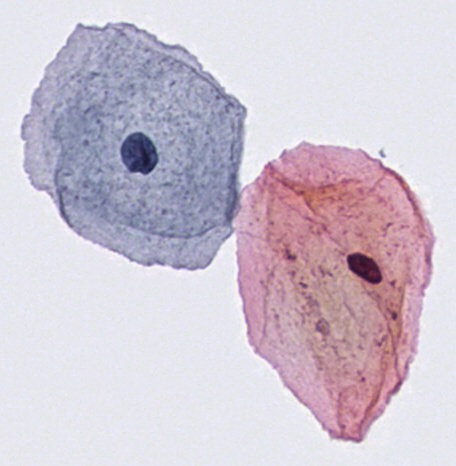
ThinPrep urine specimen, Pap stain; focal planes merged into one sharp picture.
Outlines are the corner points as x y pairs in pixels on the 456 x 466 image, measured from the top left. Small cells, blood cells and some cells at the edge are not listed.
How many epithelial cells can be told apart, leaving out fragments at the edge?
Cells identified: 2 superficial squamous cells.
Superficial squamous cell at [78 26 69 36 62 51 44 71 44 77 32 95 30 113 24 117 20 128 24 143 24 170 31 184 49 193 68 227 90 242 122 253 141 265 170 265 177 269 206 267 230 236 234 215 239 207 240 167 246 139 246 108 226 93 218 81 203 70 195 56 180 45 164 45 151 33 128 23 110 23 106 27]
Superficial squamous cell at [301 143 268 163 257 178 242 187 232 215 238 265 236 285 242 302 242 313 246 319 246 339 255 354 276 369 292 395 312 413 332 439 360 443 368 435 373 422 402 389 410 373 420 340 422 303 432 279 432 252 436 236 425 215 420 197 411 190 400 173 382 165 360 149]